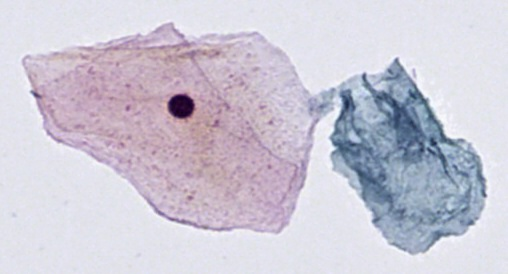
ThinPrep urine specimen, Pap stain; focal planes merged into one sharp picture.
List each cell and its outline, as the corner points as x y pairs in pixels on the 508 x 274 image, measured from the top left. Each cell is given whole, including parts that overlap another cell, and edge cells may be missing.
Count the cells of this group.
Cells identified: 2 superficial squamous cells.
- [23 59 24 71 41 111 46 133 53 140 86 152 135 186 156 213 168 221 208 231 248 229 262 233 280 233 288 225 306 179 314 147 316 122 334 107 331 92 316 97 309 94 299 81 297 71 283 50 256 31 210 33 198 39 187 39 168 23 146 35 130 35 89 47 69 47 54 53 29 55]: superficial squamous epithelial cell
- [394 59 379 73 353 76 336 87 338 115 328 138 332 147 330 163 337 174 349 182 372 215 372 222 384 239 404 252 421 255 442 237 459 237 472 227 486 205 488 186 479 154 466 139 450 137 445 133 426 97 420 93 404 66]: superficial squamous epithelial cell